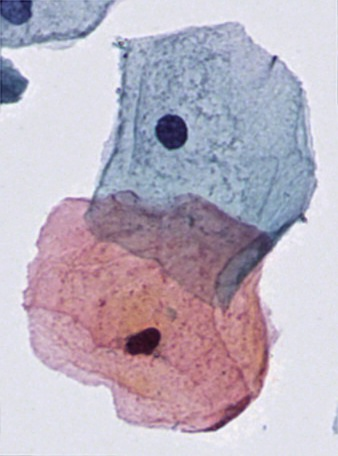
Touching or overlapping cells in a urine cytology slide.
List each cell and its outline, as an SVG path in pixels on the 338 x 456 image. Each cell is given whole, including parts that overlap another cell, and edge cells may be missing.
Superficial squamous epithelial cell at d="M237 22L190 26L169 34L131 38L120 42L121 85L117 93L119 114L113 132L101 150L97 192L89 202L85 216L89 230L98 238L120 245L141 258H147L184 289L217 306L226 305L244 280L260 269L262 259L271 252L280 237L302 221L317 188L309 105L303 86L278 57L255 44L247 36L243 26Z"
Superficial squamous epithelial cell at d="M53 208L38 232L37 254L27 268V284L21 297L27 311L30 346L37 358L46 367L81 384L110 388L113 392L117 418L133 426L175 430L185 434L212 432L223 428L249 408L265 386L271 350L279 337L259 294L261 260L266 249L256 231L206 200L195 196H183L165 206L150 204L129 192L104 194L91 200L66 198Z"
In this view: 2 superficial squamous cells.